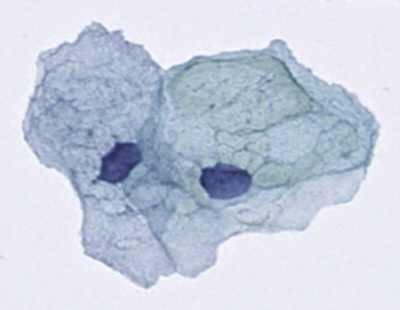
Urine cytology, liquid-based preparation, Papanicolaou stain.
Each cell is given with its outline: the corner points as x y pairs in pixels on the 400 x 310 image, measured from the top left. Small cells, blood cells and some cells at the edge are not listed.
1. Superficial squamous epithelial cell: [92 23 75 42 48 49 39 55 36 61 38 77 22 123 22 131 37 158 46 166 63 172 78 193 84 208 80 240 85 253 118 270 134 283 149 288 176 270 174 256 166 245 166 234 178 208 180 172 178 155 174 145 166 137 162 123 166 111 164 72 142 45 132 43 120 31 108 31 100 24]
2. Superficial squamous epithelial cell: [281 39 274 39 265 49 240 49 192 57 165 73 162 93 154 108 151 123 142 136 144 156 142 164 130 180 130 197 134 207 140 211 167 251 174 270 184 277 196 277 211 268 218 258 219 245 238 233 302 231 322 207 344 203 355 196 371 163 380 130 374 115 354 94 340 85 325 83 302 67]
2 superficial squamous cells.